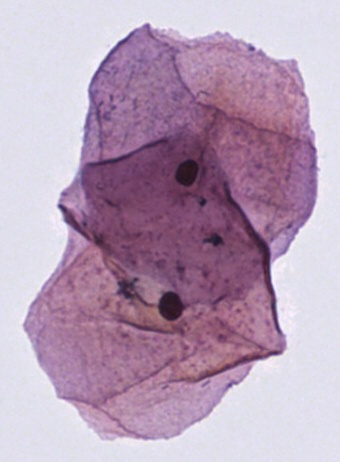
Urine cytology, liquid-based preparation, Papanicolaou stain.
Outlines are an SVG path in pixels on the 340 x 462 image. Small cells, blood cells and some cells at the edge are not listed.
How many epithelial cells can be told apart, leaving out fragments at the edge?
2 superficial squamous cells.
Superficial squamous epithelial cell at d="M144 25L121 40L108 53L92 77L89 88L90 108L84 124L82 165L75 181L59 197L58 211L70 227L97 244L111 265L124 276L156 283L168 292L198 305L227 301L240 295L266 273L271 261L287 251L316 203L318 156L308 119L310 107L300 68L295 60L274 59L251 44L221 31L196 39H185L178 31Z"
Superficial squamous epithelial cell at d="M185 129H174L157 141L111 161L89 162L84 165L85 200L77 214L69 207L60 211L68 229L63 256L30 301L24 315L26 342L38 358L53 392L74 405L103 440L122 436L162 440L179 434L207 414L214 401L225 395L228 389L240 384L254 370L256 363L284 353L289 346L278 319L275 289L268 270L267 248L236 208L209 148L198 135Z"